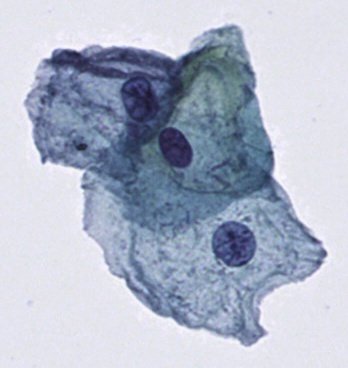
Papanicolaou-stained urine cytology from a healthy person.
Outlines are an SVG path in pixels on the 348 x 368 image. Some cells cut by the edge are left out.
- d="M56 50L48 60H42L38 65L32 90L28 92L24 102L26 112L32 120V140L42 160L78 170H96L109 182L128 181L135 172L141 152L146 146L154 144L172 122L175 111L188 93L190 78L180 63L166 58L164 54L128 46L93 44L81 52L66 48Z": superficial squamous cell
- d="M232 24L203 32L195 39L189 52L174 66L164 108L156 114L134 118L117 144L89 167V173L116 201L126 217L156 233L175 234L190 224L217 216L235 200L245 198L260 189L272 176L274 156L272 144L260 117L256 96V74L252 69L241 30Z": superficial squamous cell
- d="M87 171L82 177L83 229L101 246L104 262L111 273L122 279L144 306L160 316L176 320L182 327L207 330L214 335L234 338L245 346H252L266 335L260 323V300L284 284L300 282L312 276L324 264L328 254L320 240L297 218L286 190L272 178L267 165L253 158L206 164L192 156H175L158 143L150 142L131 147L129 151L118 150L109 161Z": superficial squamous cell
Cells identified: 3 superficial squamous cells.